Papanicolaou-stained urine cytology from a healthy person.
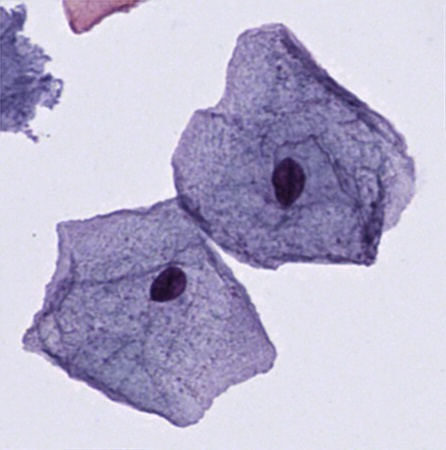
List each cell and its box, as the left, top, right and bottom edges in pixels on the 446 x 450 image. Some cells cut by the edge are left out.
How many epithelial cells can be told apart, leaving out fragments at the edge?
2 superficial squamous cells.
- left=171, top=23, right=415, bottom=269: superficial squamous cell
- left=23, top=195, right=277, bottom=427: superficial squamous cell